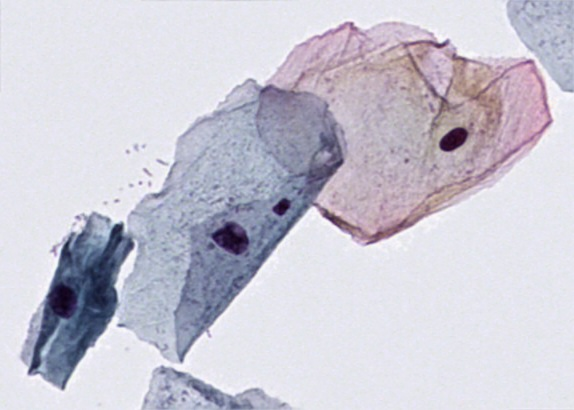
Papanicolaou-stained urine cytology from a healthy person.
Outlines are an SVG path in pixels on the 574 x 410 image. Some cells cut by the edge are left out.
1. Superficial squamous epithelial cell: d="M535 62L527 57L467 59L456 53L453 43L439 41L429 30L407 23L388 21L369 29H361L350 22L343 23L297 45L290 52L287 61L260 91L255 108V124L261 141L272 158L285 170L301 178L303 193L309 205H314L323 218L349 234L357 244L372 245L487 189L538 144L550 127L553 115L547 101V81Z"
2. Superficial squamous epithelial cell: d="M308 91L275 85L264 87L253 79H247L235 87L214 112L198 118L177 139L175 163L162 189L141 199L129 214L127 229L137 244V255L121 289L117 321L141 341L157 348L170 364H180L197 337L225 311L235 295L251 281L271 251L317 201L343 163L345 152L339 125L326 104Z"
3. Superficial squamous epithelial cell: d="M99 213L88 214L80 228L65 239L51 287L31 316L19 355L29 375H41L60 389L64 388L81 358L110 323L119 299L115 281L133 249V238L127 229Z"
Cells identified: 3 superficial squamous cells.